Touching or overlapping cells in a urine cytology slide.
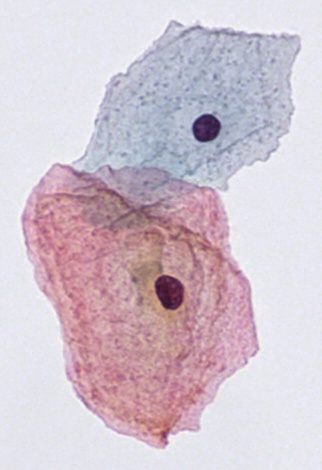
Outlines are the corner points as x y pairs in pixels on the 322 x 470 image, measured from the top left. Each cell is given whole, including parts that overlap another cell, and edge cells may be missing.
1. Superficial squamous cell: [300 39 291 33 265 35 244 33 226 27 187 27 179 21 171 22 165 33 133 61 125 73 113 77 107 85 105 99 95 118 93 137 77 165 83 182 81 199 89 221 105 229 122 229 136 220 155 223 177 211 183 203 201 191 223 191 234 174 244 166 268 160 277 151 279 141 291 125 291 67 301 48]
2. Superficial squamous cell: [57 163 49 169 27 197 21 216 21 227 36 285 45 293 59 315 67 378 82 404 107 427 119 434 163 449 173 433 198 432 204 408 224 380 245 366 259 351 251 285 231 254 229 221 225 206 219 194 213 189 188 183 158 169 84 173 71 165]
2 superficial squamous cells.